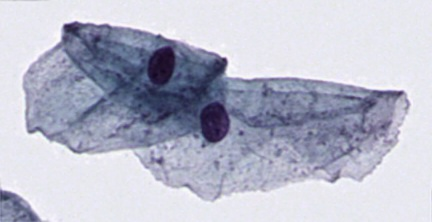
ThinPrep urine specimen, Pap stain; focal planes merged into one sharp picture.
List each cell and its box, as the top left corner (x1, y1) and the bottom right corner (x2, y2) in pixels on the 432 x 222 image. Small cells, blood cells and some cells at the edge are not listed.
Superficial squamous cell at x1=23, y1=21, x2=229, y2=153
Superficial squamous cell at x1=123, y1=74, x2=410, y2=202
2 superficial squamous cells.